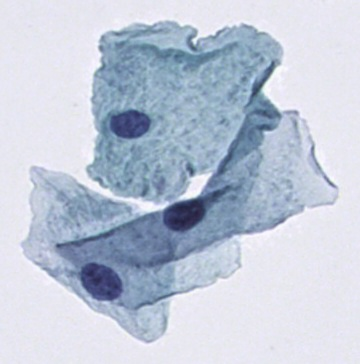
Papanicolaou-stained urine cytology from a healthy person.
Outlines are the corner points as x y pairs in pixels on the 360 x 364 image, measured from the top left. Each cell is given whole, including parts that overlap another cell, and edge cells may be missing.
1. Superficial squamous epithelial cell: [272 36 243 24 202 38 192 27 167 20 155 24 133 24 126 29 106 32 98 43 102 60 92 79 92 115 97 137 94 156 88 168 89 176 122 198 138 198 159 204 183 195 188 189 190 179 196 174 215 174 229 164 248 162 261 144 264 134 276 126 280 115 262 93 264 83 284 56 282 46]
2. Superficial squamous epithelial cell: [338 187 328 179 316 160 312 130 303 115 291 109 276 112 258 109 240 129 228 155 207 182 201 196 178 201 160 213 83 242 61 245 59 252 62 258 81 265 99 278 117 303 127 310 136 310 142 305 169 296 204 288 216 279 224 280 239 271 237 236 270 231 304 211 331 206 338 197]
3. Superficial squamous epithelial cell: [33 169 31 182 34 191 30 199 33 220 29 233 22 241 27 258 38 263 78 294 92 311 116 319 129 329 138 342 152 342 161 337 168 329 179 245 177 236 166 227 161 214 148 212 133 201 112 200 96 194 73 178 52 173 43 166]
Cells identified: 3 superficial squamous cells.